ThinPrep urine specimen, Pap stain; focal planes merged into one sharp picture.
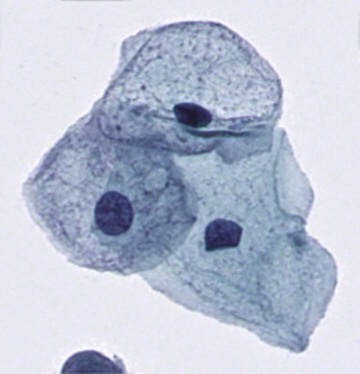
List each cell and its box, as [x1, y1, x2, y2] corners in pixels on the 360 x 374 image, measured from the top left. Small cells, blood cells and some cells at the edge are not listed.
Superficial squamous cells: [90, 21, 284, 165]; [22, 95, 198, 276]; [96, 101, 337, 352]
3 superficial squamous cells.